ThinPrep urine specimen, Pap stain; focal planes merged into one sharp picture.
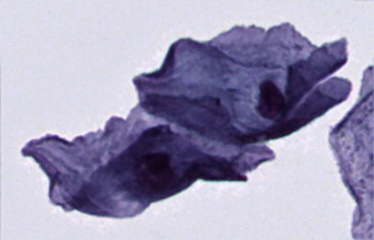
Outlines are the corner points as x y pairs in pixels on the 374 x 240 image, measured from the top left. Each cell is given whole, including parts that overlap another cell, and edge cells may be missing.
Superficial squamous cell at [347 40 341 38 315 47 298 35 296 28 289 22 270 31 260 26 234 26 212 42 177 40 161 65 150 74 137 75 133 79 138 102 144 107 148 120 158 127 186 139 201 140 221 147 260 147 290 138 349 99 354 84 333 77 349 63]
Superficial squamous cell at [21 152 25 158 35 160 49 179 50 201 64 210 79 210 101 218 134 218 149 204 181 193 199 180 245 181 254 168 275 158 265 145 244 144 233 136 219 136 183 124 173 124 143 106 136 107 126 120 113 118 102 130 80 135 72 140 53 134 35 138 27 143]
In this view: 2 superficial squamous cells.